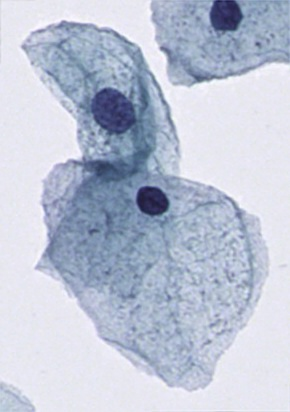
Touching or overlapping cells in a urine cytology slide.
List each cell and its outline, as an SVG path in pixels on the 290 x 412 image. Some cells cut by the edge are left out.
1. Superficial squamous cell: d="M26 37L23 50L39 78L60 105L77 120V142L81 161L90 175L111 182L131 180L163 184L179 174L181 146L171 110L141 50L115 30L88 22H57L35 30Z"
2. Superficial squamous cell: d="M57 165L49 172L43 186L41 202L45 210V226L49 238L37 270L59 279L94 321L101 338L119 350L139 370L157 376L175 388L203 389L212 380L222 353L231 346L249 321L269 273V252L261 236L258 220L253 214L241 210L233 198L211 186L161 173L139 162L77 160Z"
Cells identified: 2 superficial squamous cells.